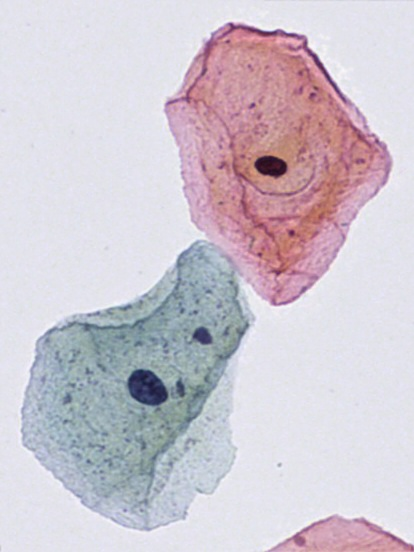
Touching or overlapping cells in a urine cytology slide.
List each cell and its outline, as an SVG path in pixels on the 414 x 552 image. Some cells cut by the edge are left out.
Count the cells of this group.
In this view: 2 superficial squamous cells.
Superficial squamous cell at d="M230 22L214 31L185 73L179 91L165 103V115L179 149L183 196L189 204L192 222L211 244L226 255L241 279L262 299L277 306H286L306 293L331 266L347 238L349 224L362 206L385 186L393 162L384 142L369 128L365 116L334 85L319 56L310 50L304 35L282 30H260L247 24Z"
Superficial squamous cell at d="M207 240H197L180 255L168 275L139 299L123 306H114L90 314H74L41 336L35 344V360L21 414L23 444L86 507L128 528L154 530L184 519L194 497L197 494H213L235 462V445L229 422L235 380L233 355L255 317L246 303L235 266L224 251Z"